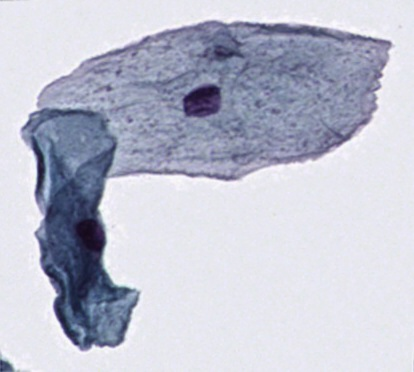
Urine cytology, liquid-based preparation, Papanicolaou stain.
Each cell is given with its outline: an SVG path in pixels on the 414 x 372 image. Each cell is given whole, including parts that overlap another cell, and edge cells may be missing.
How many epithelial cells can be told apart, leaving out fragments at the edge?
Cells identified: 2 superficial squamous cells.
- d="M393 47L387 40L309 24H225L209 20L145 36L123 48L86 60L75 71L53 80L39 94L37 104L39 112L52 120L61 137L83 151L85 166L103 176L167 174L232 182L265 166L315 160L359 134L377 112V92L381 87V74Z": superficial squamous epithelial cell
- d="M38 111L27 118V126L21 136L39 163L35 198L42 210L43 219L35 230L41 251L40 265L48 274L55 290L54 312L57 322L82 352H87L92 347L120 348L126 340L132 313L139 306L142 292L138 289L124 290L115 287L104 267L105 228L100 210L117 138L104 126L99 113H65L57 108Z": superficial squamous epithelial cell